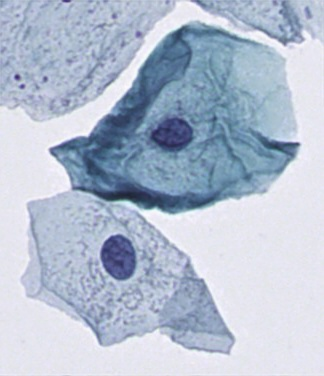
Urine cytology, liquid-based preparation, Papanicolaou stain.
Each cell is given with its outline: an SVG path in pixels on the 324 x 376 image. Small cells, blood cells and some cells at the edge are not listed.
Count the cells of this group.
Cells identified: 2 superficial squamous cells.
- d="M281 56L262 44L240 39L216 26L202 22L188 23L164 36L139 69L129 91L112 112L96 124L88 137L73 138L52 146L50 154L66 168L76 189L94 193L108 202L127 200L145 210L160 208L168 214H181L206 208L222 200L262 194L270 188L300 151L296 138L294 107L286 82V65Z": superficial squamous cell
- d="M31 201L28 206L30 262L22 277L27 295L88 324L104 346H112L127 338L161 330L186 348L208 352L231 351L234 346L233 334L226 328L214 306L208 286L197 276L189 256L175 247L137 209L126 202L104 198L88 190H70L51 198Z": superficial squamous cell